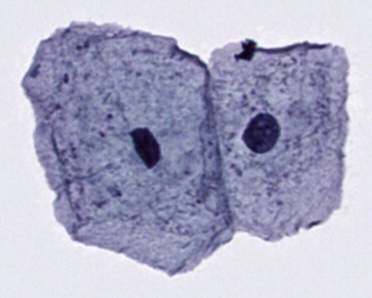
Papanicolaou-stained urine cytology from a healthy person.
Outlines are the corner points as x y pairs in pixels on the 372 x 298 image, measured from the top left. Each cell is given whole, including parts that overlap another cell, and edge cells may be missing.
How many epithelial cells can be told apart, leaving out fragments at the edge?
In this view: 2 superficial squamous cells.
- [246 39 214 50 208 59 208 112 204 122 206 177 202 198 209 209 224 215 238 231 265 241 280 241 303 229 321 225 342 203 342 186 346 173 344 147 350 125 346 113 350 61 345 50 332 45 304 41 286 47 265 49 259 47 254 39]: superficial squamous epithelial cell
- [72 23 39 44 34 61 22 80 22 89 31 101 36 116 36 154 44 167 46 182 56 191 54 217 78 243 116 251 170 275 187 273 230 241 236 229 220 165 218 113 212 96 210 72 198 55 181 50 171 37 127 29 116 23]: superficial squamous epithelial cell